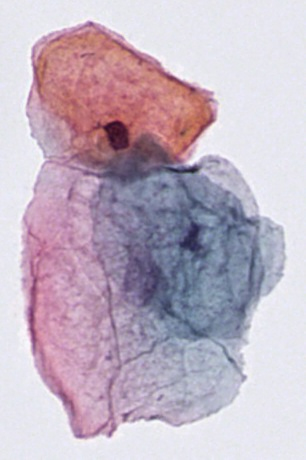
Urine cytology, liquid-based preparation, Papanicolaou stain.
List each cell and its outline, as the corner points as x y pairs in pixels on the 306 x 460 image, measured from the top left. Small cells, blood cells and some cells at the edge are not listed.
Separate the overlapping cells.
Cells identified: 3 superficial squamous cells.
1. Superficial squamous epithelial cell: [33 44 33 82 25 112 32 137 41 146 44 155 55 162 77 166 115 182 134 182 159 169 187 165 195 154 197 140 217 120 219 106 211 90 173 76 153 56 133 47 123 36 97 22 85 22 55 30]
2. Superficial squamous epithelial cell: [143 142 119 158 106 171 91 204 93 246 114 281 117 301 123 308 136 308 158 320 179 336 241 340 249 334 251 317 258 303 282 278 285 270 285 234 279 224 259 215 253 194 235 167 225 158 208 154 196 166 172 161 155 142]
3. Superficial squamous epithelial cell: [154 138 138 142 125 154 108 162 96 154 49 158 41 166 35 179 35 191 21 221 21 290 25 296 25 322 31 356 43 383 64 405 72 434 81 440 111 436 118 427 127 422 161 420 173 426 195 422 212 415 233 401 245 382 243 350 251 327 251 316 263 294 257 215 247 211 233 194 213 184 197 169 175 162 166 147]